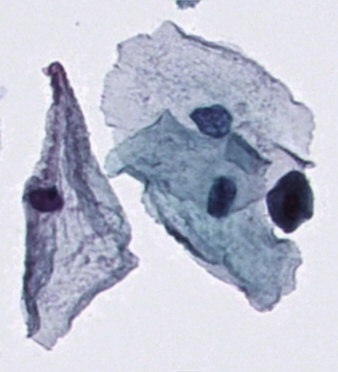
Urine cytology, liquid-based preparation, Papanicolaou stain.
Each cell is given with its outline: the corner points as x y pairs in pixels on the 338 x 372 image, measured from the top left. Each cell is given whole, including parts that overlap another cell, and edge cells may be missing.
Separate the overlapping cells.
Cells identified: 3 superficial squamous cells and 1 urothelial cell.
- [118 43 118 60 105 74 100 103 104 109 104 121 111 126 124 168 133 179 164 191 179 201 195 202 209 215 226 216 234 215 243 207 260 202 275 193 291 189 304 176 304 169 312 164 308 158 308 150 315 129 315 119 307 106 295 103 288 85 276 75 263 70 246 55 225 46 190 41 179 28 167 23 160 24 150 35 137 33 123 38]: superficial squamous epithelial cell
- [59 62 52 62 44 68 51 83 53 100 45 122 43 150 33 176 25 182 23 206 27 216 27 253 21 308 27 336 47 350 66 335 75 317 95 296 126 277 138 264 136 255 129 249 131 225 127 214 91 150 91 139 83 111 67 78 67 72]: superficial squamous epithelial cell
- [303 172 285 174 265 199 271 220 283 232 295 232 313 215 315 196]: urothelial cell
- [159 112 147 125 112 147 104 161 106 172 111 176 125 172 142 181 141 202 151 218 209 274 237 287 246 295 254 309 269 312 281 297 295 288 295 272 301 264 297 246 289 239 277 236 269 220 265 198 269 181 275 174 271 162 236 132 203 127 170 112]: superficial squamous epithelial cell